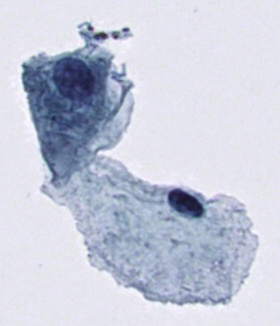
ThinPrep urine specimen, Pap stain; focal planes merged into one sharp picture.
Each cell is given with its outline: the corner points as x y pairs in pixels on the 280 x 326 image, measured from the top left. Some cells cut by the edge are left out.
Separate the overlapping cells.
2 superficial squamous cells.
Superficial squamous cell at [130 28 99 31 83 22 78 28 83 40 82 45 58 55 36 54 22 68 23 91 29 98 32 125 39 134 42 156 54 176 52 184 56 187 65 185 74 172 90 165 100 148 118 146 128 131 136 105 126 74 126 63 123 62 122 73 119 73 114 63 117 53 106 48 103 42 109 39 124 40 136 36]
Superficial squamous cell at [42 134 39 154 44 167 44 179 40 190 62 208 72 211 75 226 82 234 86 256 93 270 108 274 118 288 131 288 143 299 156 304 218 307 229 304 237 297 255 262 259 247 258 239 251 233 252 220 242 202 222 194 207 199 183 184 152 186 131 172 121 160 89 150 86 139 82 136 52 132]